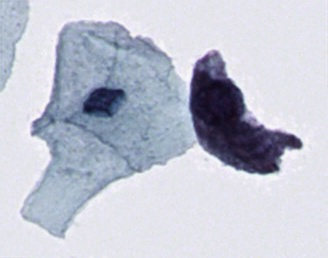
ThinPrep urine specimen, Pap stain; focal planes merged into one sharp picture.
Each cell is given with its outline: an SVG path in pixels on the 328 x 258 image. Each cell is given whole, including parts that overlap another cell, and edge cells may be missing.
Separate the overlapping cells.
In this view: 2 superficial squamous cells.
- d="M208 52L195 64L188 96L199 146L226 165L257 175L278 173L285 152L300 149L302 141L295 135L262 127L246 107L242 91L226 73L222 55L217 51Z": superficial squamous epithelial cell
- d="M116 21H74L63 26L56 42V69L50 103L30 126L32 136L47 142L52 157L49 166L20 210L24 219L42 226L56 237L65 236L75 216L104 187L113 181L142 173L152 166L164 165L187 152L196 143L187 89L174 69L173 61L152 40L132 36Z": superficial squamous epithelial cell